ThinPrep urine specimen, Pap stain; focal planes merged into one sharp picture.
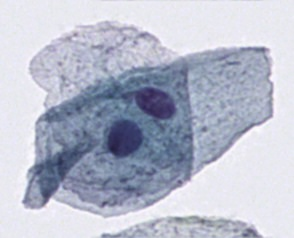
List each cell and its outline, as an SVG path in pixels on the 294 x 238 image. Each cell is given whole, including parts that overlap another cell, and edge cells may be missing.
Superficial squamous epithelial cell at d="M79 26L36 52L30 65L32 80L46 93L45 115L56 138L57 166L65 185L71 192L78 194L85 204L130 208L158 198L191 179L194 138L190 71L185 57L158 35L139 26L124 22Z"
Superficial squamous epithelial cell at d="M269 50L251 47L193 52L171 63L135 69L105 79L56 104L37 122V161L24 190L23 203L26 210L38 212L47 204L64 203L94 215L123 217L155 206L169 193L212 166L248 132L274 118Z"
2 superficial squamous cells.